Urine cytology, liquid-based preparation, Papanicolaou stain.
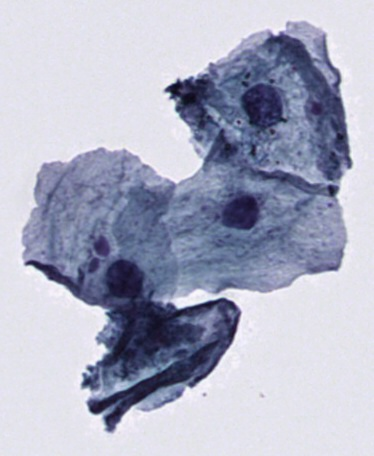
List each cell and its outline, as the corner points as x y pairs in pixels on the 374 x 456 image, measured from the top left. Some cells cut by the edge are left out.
Superficial squamous cell at [167 86 178 125 186 133 191 145 216 169 238 175 255 186 285 197 325 199 340 195 339 191 352 169 346 139 345 91 343 80 330 54 327 34 316 23 292 20 254 35 213 64]
Superficial squamous cell at [116 228 118 243 129 260 152 286 165 287 174 296 187 296 196 290 218 294 231 288 273 292 287 287 304 274 337 270 343 262 343 252 347 246 347 230 343 223 341 206 337 201 336 187 329 184 311 184 297 176 253 168 239 159 239 148 231 138 224 139 203 168 185 181 169 187 145 188 135 193]
Superficial squamous cell at [50 162 38 172 33 191 35 208 21 233 21 260 24 265 36 268 57 284 63 284 85 303 101 306 110 314 122 318 171 299 177 284 177 264 169 248 169 232 163 216 173 193 172 184 126 150 97 148 67 162]
Superficial squamous cell at [236 302 214 299 183 306 163 301 155 302 134 314 105 353 84 370 80 387 90 412 103 426 116 432 130 417 168 405 193 391 213 371 235 340 242 319 242 311]
4 superficial squamous cells.